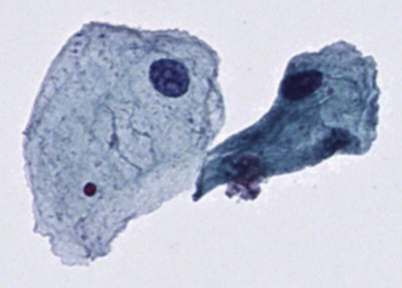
Urine cytology, liquid-based preparation, Papanicolaou stain.
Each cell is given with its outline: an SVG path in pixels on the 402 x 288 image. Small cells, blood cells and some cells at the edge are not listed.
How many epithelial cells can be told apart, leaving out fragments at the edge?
Cells identified: 2 superficial squamous cells.
Superficial squamous cell at d="M375 58L363 55L347 42H335L323 50L302 52L292 57L285 66L279 92L269 112L257 124L227 139L208 156L193 186L194 200H199L215 186H226L230 195L242 200H253L258 196L259 183L272 176L299 172L339 154H367L374 143L379 125L381 92L377 86Z"
Superficial squamous cell at d="M203 40L183 30H136L105 22H89L73 34L50 64L36 96L31 119L25 128L23 156L26 180L33 194L35 230L51 242L52 251L66 265L85 266L108 254L116 235L131 219L153 212L165 200L194 185L205 164L208 149L225 124V102L217 82L219 58Z"